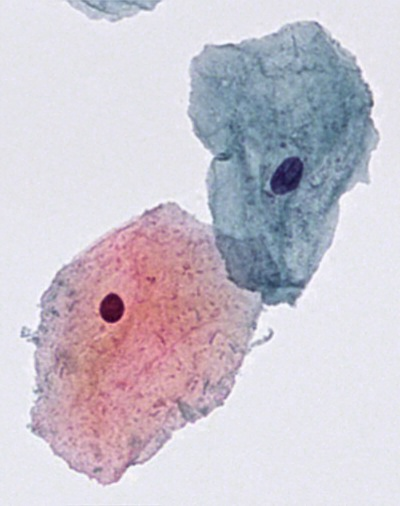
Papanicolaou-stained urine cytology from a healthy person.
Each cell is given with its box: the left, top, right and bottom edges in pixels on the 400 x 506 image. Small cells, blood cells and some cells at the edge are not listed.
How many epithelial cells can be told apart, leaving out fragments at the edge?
Cells identified: 2 superficial squamous cells.
Superficial squamous cells: left=188, top=21, right=380, bottom=305; left=30, top=201, right=280, bottom=485